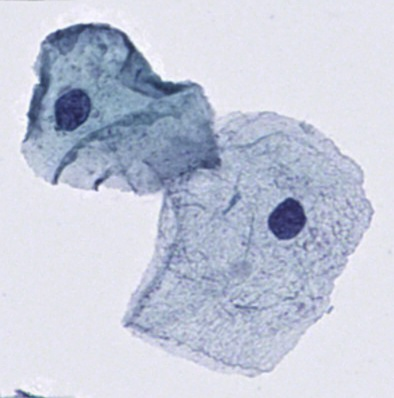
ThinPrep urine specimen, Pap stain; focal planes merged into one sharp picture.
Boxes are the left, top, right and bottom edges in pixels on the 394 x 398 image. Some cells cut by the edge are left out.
Superficial squamous epithelial cell at left=21, top=23, right=219, bottom=195
Superficial squamous epithelial cell at left=123, top=111, right=373, bottom=377
Cells identified: 2 superficial squamous cells.